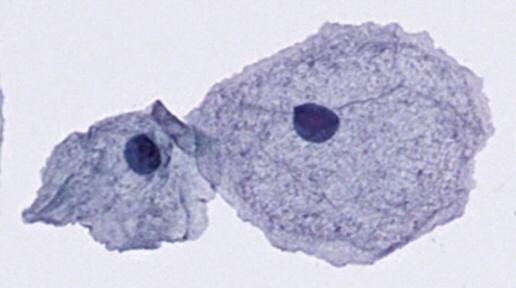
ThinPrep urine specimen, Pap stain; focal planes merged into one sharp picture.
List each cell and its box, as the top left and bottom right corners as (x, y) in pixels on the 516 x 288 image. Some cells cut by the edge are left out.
Superficial squamous cells: (184, 21), (494, 269); (22, 100), (226, 252)
In this view: 2 superficial squamous cells.